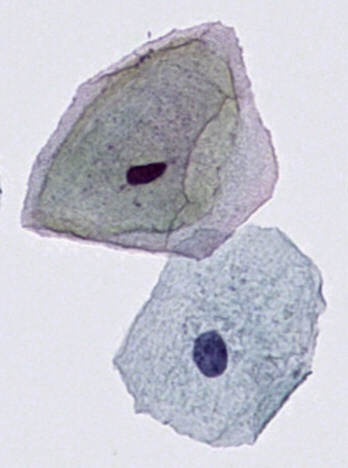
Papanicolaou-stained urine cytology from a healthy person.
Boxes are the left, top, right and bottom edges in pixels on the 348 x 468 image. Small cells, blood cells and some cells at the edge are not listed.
Superficial squamous epithelial cell at left=20, top=22, right=280, bottom=260
Superficial squamous epithelial cell at left=112, top=224, right=326, bottom=448
In this view: 2 superficial squamous cells.